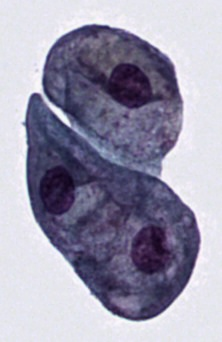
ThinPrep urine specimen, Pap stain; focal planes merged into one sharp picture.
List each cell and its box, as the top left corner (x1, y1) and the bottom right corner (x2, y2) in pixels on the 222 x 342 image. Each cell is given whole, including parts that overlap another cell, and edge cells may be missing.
Superficial squamous cells: x1=43, y1=25, x2=183, y2=187; x1=23, y1=90, x2=143, y2=246; x1=35, y1=147, x2=201, y2=321; x1=51, y1=159, x2=203, y2=324
4 superficial squamous cells.